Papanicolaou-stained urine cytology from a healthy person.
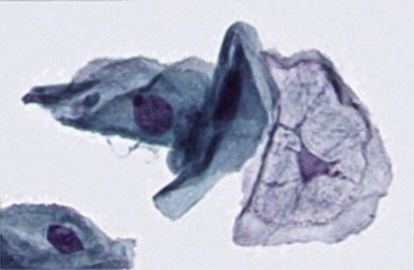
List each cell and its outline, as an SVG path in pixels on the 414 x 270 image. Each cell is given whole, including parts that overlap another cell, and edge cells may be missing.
Superficial squamous cell at d="M217 70L211 63L197 57H186L167 67L143 55L129 59L99 57L77 71L70 82L31 89L24 96V102L42 106L61 124L71 129L90 131L107 137L137 139L149 145L174 149L188 146L207 133L211 121Z"
Superficial squamous cell at d="M246 22L239 21L227 29L203 116L197 125L177 139L170 150L167 160L177 177L155 193L153 198L158 210L170 219L181 217L217 179L238 171L258 150L268 131L271 105L261 91L257 72V55L261 44L255 29Z"
Superficial squamous cell at d="M232 25L229 31L230 39L244 45L251 53L245 89L249 97L258 104L267 121L258 154L247 161L241 171V207L233 223V241L241 247L313 241L339 243L365 231L374 222L379 202L388 193L393 180L391 160L366 107L322 52L306 49L293 55H282L274 49H263L250 25Z"
In this view: 3 superficial squamous cells.